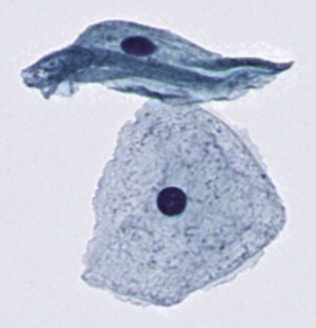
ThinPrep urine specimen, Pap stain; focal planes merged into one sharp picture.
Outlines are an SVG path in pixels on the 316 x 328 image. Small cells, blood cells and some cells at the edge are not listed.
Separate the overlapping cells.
Cells identified: 2 superficial squamous cells.
Superficial squamous epithelial cell at d="M20 78L25 85L36 88L47 98L70 97L79 84H101L116 92L140 94L168 106H191L201 102H232L246 92L262 87L291 67L292 62L261 58H225L161 28L128 20H106L86 28L72 45L46 54L36 64L22 70Z"
Superficial squamous epithelial cell at d="M150 100L142 106L133 120L120 129L114 155L105 166L96 186L92 202L96 225L84 252L82 281L94 288L108 290L128 304L174 306L194 290L225 283L243 270L252 268L262 258L266 246L283 228L286 210L257 150L245 132L232 128L214 112L198 104L182 100Z"